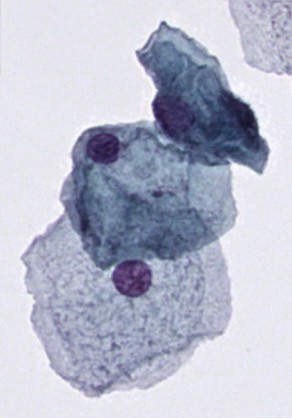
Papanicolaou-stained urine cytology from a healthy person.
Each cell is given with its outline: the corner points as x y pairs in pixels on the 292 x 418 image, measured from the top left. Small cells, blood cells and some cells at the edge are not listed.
- [161 24 145 45 136 51 136 57 158 89 158 95 152 99 152 115 160 137 180 147 190 161 204 167 221 167 231 161 246 165 257 173 264 173 268 166 270 147 260 134 256 117 247 102 229 87 220 61 184 32 169 23]: superficial squamous cell
- [228 161 217 150 198 141 168 138 157 124 148 121 91 127 78 137 72 147 72 169 62 183 60 201 66 209 66 220 89 257 102 269 110 269 129 259 178 259 192 255 218 240 233 225 236 219 236 203 232 198 232 171]: superficial squamous cell
- [195 209 166 199 134 195 83 197 67 207 65 216 48 225 24 251 24 285 34 298 34 309 30 314 34 331 44 345 52 369 86 396 100 397 110 391 148 389 182 367 202 343 211 341 226 330 232 314 228 267 219 243 219 235 204 215]: superficial squamous cell
3 superficial squamous cells.